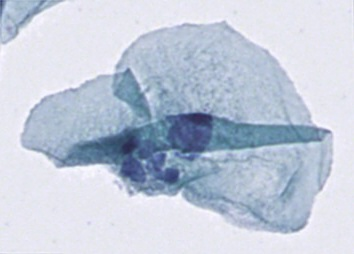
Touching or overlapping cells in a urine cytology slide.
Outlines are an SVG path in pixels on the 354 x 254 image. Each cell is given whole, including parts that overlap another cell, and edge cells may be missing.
Superficial squamous epithelial cell at d="M171 132L165 124L152 121L145 97L135 77L126 71H118L96 77L75 89L53 93L43 98L27 117L21 143L31 151L45 153L58 167L94 163L115 165L150 147L168 146L171 143Z"
Superficial squamous epithelial cell at d="M134 41L120 59L112 76L113 89L121 100L143 117V122L111 138L87 146L88 152L115 169L128 193L170 195L180 191L193 204L216 211L235 225L246 229L296 233L304 228L311 213L313 199L329 177L333 158V135L331 131L312 124L304 102L277 59L236 32L231 25L221 21L207 25L185 23L145 33Z"
Superficial squamous epithelial cell at d="M160 121L159 125L168 144L193 159L191 169L181 183V193L189 203L213 211L243 229L272 233H297L304 229L317 194L323 189L331 172L333 137L329 130L313 125L248 127L205 115H174Z"
In this view: 3 superficial squamous cells.